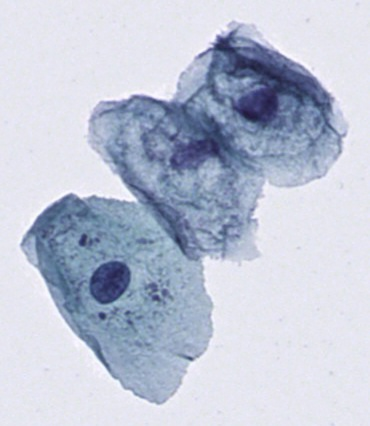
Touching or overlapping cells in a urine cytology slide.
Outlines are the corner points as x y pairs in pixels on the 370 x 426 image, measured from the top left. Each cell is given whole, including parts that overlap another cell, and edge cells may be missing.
1. Superficial squamous epithelial cell: [229 23 215 39 212 48 198 56 177 81 177 93 171 105 175 123 195 147 213 155 232 169 253 175 261 181 280 187 298 187 323 177 341 155 343 136 347 132 345 117 333 95 303 65 274 50 264 40 258 28 238 21]
2. Superficial squamous epithelial cell: [95 107 89 117 87 141 109 169 125 183 135 199 154 216 185 253 198 259 209 257 223 261 252 261 258 257 259 225 255 209 265 186 265 175 254 160 229 141 216 122 189 105 161 101 145 95 132 95 122 101 103 101]
3. Superficial squamous epithelial cell: [69 193 36 218 23 238 21 250 44 277 56 307 68 326 95 352 108 372 137 396 153 403 165 403 182 383 190 363 205 353 213 335 213 303 207 295 203 271 205 245 188 218 177 207 164 201 123 201 99 195 80 197]
Cells identified: 3 superficial squamous cells.